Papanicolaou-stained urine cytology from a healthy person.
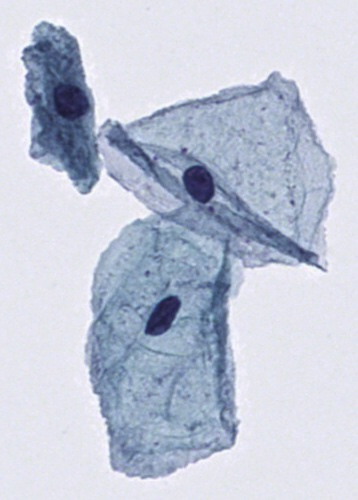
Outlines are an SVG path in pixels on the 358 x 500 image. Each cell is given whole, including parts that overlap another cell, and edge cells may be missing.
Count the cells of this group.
3 superficial squamous cells.
Superficial squamous epithelial cell at d="M42 22L33 32L32 43L21 54L27 69L25 98L33 110L29 154L41 164L67 174L80 193L89 194L101 176V159L95 137V100L85 80L81 52L76 40L60 26Z"
Superficial squamous epithelial cell at d="M100 130L99 144L108 174L145 204L157 220L197 236L227 241L232 256L249 268L267 264H307L327 270L325 220L335 196L337 162L319 142L298 88L279 72H273L258 86L227 88L207 98L167 106L130 124L110 121Z"
Superficial squamous epithelial cell at d="M228 210H206L190 206L175 216H150L133 221L123 228L97 262L90 300L93 322L85 343V360L93 391L99 399L101 414L109 429L111 468L131 478H164L195 460L227 450L235 444L239 418L235 393L237 372L229 342V301L242 286L245 242L235 228L234 214Z"